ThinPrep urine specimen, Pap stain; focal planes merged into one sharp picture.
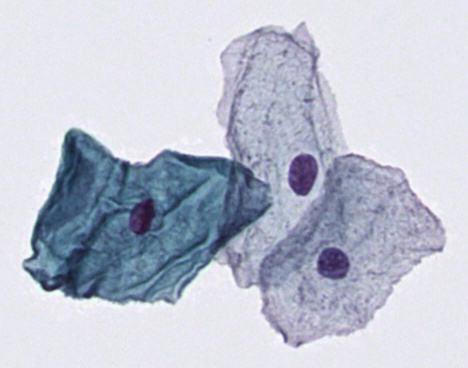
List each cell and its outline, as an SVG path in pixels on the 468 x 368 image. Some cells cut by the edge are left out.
- d="M304 24L292 32H286L278 26L261 27L233 40L220 58L224 90L216 107V118L224 129L226 148L234 159L226 201L224 236L235 245L239 263L249 269L258 286H271L285 279L294 270L309 263L335 238L344 215L347 189L360 160L358 155L348 152L334 94L328 80L319 72V52Z": superficial squamous epithelial cell
- d="M66 133L62 142L56 182L36 221L32 236L34 252L22 263L23 271L45 290H57L80 300L100 298L115 304H176L189 283L210 262L235 266L238 258L234 242L265 214L270 205V188L246 167L224 157L192 156L174 150H163L150 162L136 164L115 158L100 142L79 128H72Z": superficial squamous epithelial cell
- d="M397 167L376 164L357 154L338 159L326 174L321 194L286 236L265 254L256 273V282L262 294V315L288 345L297 348L324 336H346L362 329L383 307L396 282L404 278L421 259L438 253L446 246V234L440 220L420 202L410 189L406 174Z": superficial squamous epithelial cell
In this view: 3 superficial squamous cells.